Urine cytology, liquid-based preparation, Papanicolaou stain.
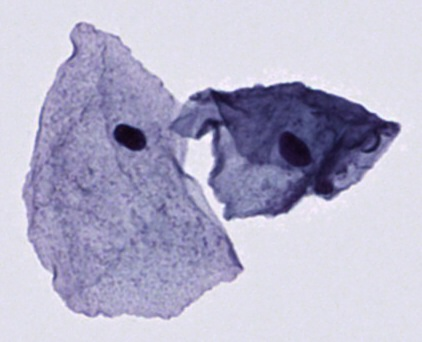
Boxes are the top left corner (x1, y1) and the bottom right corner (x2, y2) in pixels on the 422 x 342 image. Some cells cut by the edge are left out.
Superficial squamous cell at x1=173, y1=83, x2=400, y2=219
Superficial squamous cell at x1=23, y1=22, x2=244, y2=321
Cells identified: 2 superficial squamous cells.